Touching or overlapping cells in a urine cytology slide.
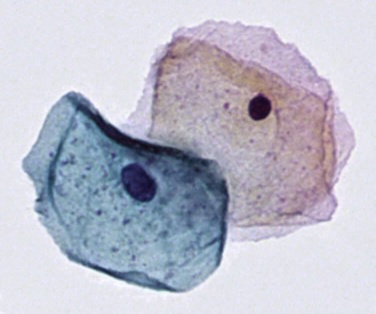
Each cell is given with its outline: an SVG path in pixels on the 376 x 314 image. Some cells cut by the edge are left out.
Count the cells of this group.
2 superficial squamous cells.
1. Superficial squamous cell: d="M176 29L172 38L154 56L140 104L128 121L129 127L142 133L162 153L172 171L193 177L202 183L222 208L226 225L235 241L276 239L306 225L328 221L338 202L333 193L334 183L354 149L356 139L327 80L317 73L298 47L284 42L269 27L205 21L195 27Z"
2. Superficial squamous cell: d="M50 109L35 146L22 161V168L36 187L34 211L62 253L71 261L108 277L154 291L185 293L206 280L221 263L228 237V185L220 167L212 160L192 155L184 149L133 139L106 121L82 94L71 91Z"